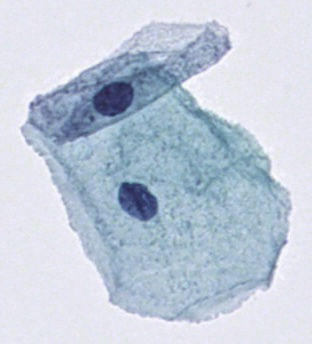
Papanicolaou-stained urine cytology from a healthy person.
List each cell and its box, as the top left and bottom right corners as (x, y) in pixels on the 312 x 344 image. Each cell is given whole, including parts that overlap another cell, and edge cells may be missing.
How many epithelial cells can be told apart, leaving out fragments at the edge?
Cells identified: 2 superficial squamous cells.
- (26, 22), (230, 144): superficial squamous epithelial cell
- (22, 61), (292, 322): superficial squamous epithelial cell